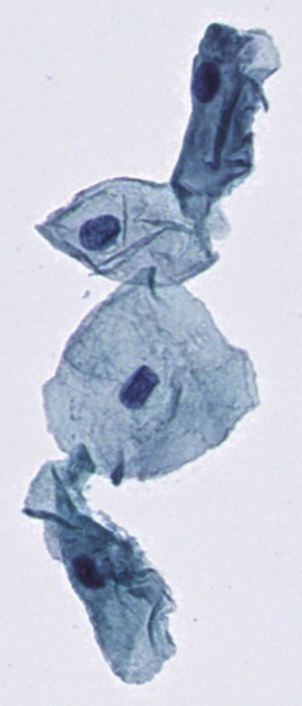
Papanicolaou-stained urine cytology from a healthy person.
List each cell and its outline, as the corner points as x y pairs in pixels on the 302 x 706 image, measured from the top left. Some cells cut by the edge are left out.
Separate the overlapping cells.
Cells identified: 4 superficial squamous cells.
Superficial squamous epithelial cell at [263 27 233 32 222 24 212 24 208 27 206 37 199 41 193 55 191 122 172 173 172 187 185 214 192 219 210 220 217 200 229 196 233 188 245 181 255 169 255 144 251 128 258 107 262 106 263 110 268 110 265 78 281 65 281 54 275 39]
Superficial squamous epithelial cell at [36 224 45 239 54 247 74 252 92 272 113 279 159 286 179 285 195 272 214 264 218 256 214 251 213 238 223 238 227 229 227 221 222 213 187 179 175 178 164 183 153 183 125 175 105 178 77 189 68 196 65 208 43 223]
Superficial squamous epithelial cell at [153 274 120 286 103 303 92 308 65 344 55 375 43 383 41 389 47 427 59 449 70 459 87 465 91 472 107 475 117 485 127 479 147 481 163 477 187 461 221 445 239 420 259 404 257 375 245 351 223 339 204 304 184 286 163 283]
Superficial squamous epithelial cell at [77 447 65 459 48 461 39 469 27 491 23 514 44 523 47 549 51 556 66 567 72 587 87 609 97 645 114 673 126 683 140 685 151 681 165 662 177 653 169 631 169 619 175 611 175 600 171 589 150 564 140 544 105 515 95 515 91 510 87 499 87 482 96 472 95 463 88 448]